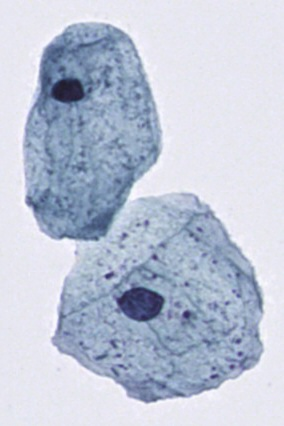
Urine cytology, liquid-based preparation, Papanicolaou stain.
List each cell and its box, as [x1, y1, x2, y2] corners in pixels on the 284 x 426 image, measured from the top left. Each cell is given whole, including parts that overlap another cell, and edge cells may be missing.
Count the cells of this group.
Cells identified: 2 superficial squamous cells.
Superficial squamous cells: [22, 23, 162, 241]; [52, 193, 264, 403]